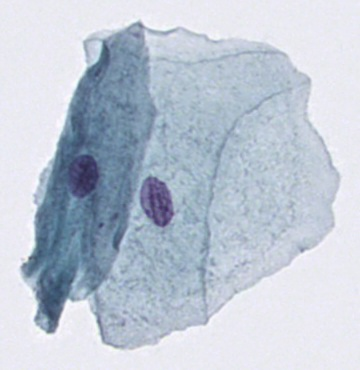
Touching or overlapping cells in a urine cytology slide.
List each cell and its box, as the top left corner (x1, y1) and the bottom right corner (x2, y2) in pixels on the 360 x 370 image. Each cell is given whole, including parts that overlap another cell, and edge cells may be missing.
1. Superficial squamous epithelial cell: x1=20, y1=23, x2=156, y2=333
2. Superficial squamous epithelial cell: x1=83, y1=25, x2=342, y2=350
2 superficial squamous cells.